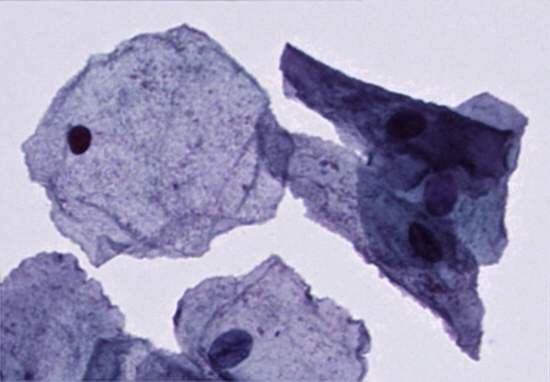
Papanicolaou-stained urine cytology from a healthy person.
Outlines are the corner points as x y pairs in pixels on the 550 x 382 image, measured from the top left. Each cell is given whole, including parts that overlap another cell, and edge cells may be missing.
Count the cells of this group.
Cells identified: 5 superficial squamous cells.
- [286 42 281 82 283 97 311 109 339 143 368 168 384 177 419 186 437 195 478 199 493 194 508 175 509 159 517 140 513 134 504 134 474 116 456 109 418 101 367 85 341 70 325 65 310 53]: superficial squamous cell
- [189 25 179 25 163 33 144 33 131 37 119 44 113 53 98 53 89 58 82 71 56 95 35 132 23 145 29 177 44 188 51 201 51 221 67 239 75 241 96 265 103 265 111 257 121 253 136 259 200 257 206 253 212 238 237 226 259 225 273 219 285 193 293 161 293 139 275 119 269 105 268 93 222 46 203 31]: superficial squamous cell
- [517 107 498 97 442 113 415 127 379 137 364 151 358 163 360 218 367 243 380 262 397 267 430 264 465 267 486 266 501 261 509 245 505 224 507 192 518 167 518 148 529 125 529 120]: superficial squamous cell
- [288 131 293 139 293 161 285 192 299 199 304 218 345 241 397 287 426 304 438 325 455 339 459 347 472 359 480 360 486 306 478 296 482 266 430 264 397 267 380 262 367 243 360 218 358 163 361 156 355 150 329 140 305 137]: superficial squamous cell
- [175 311 173 330 182 351 177 356 190 368 193 379 361 381 369 374 367 355 371 349 371 338 365 324 335 301 315 296 305 279 277 255 267 257 262 264 240 277 218 275 203 279 181 297]: superficial squamous cell